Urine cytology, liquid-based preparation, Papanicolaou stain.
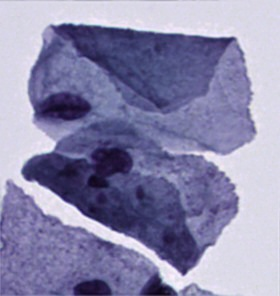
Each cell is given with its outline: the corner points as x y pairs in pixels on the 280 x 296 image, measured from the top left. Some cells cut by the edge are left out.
Superficial squamous epithelial cell at [45 27 42 51 30 73 28 94 37 127 70 152 83 154 106 146 147 138 172 152 229 154 252 142 256 137 256 125 250 113 252 88 243 50 234 37 136 32 126 28 74 24]
Superficial squamous epithelial cell at [23 165 22 174 26 179 40 183 104 226 138 238 181 274 188 274 198 264 202 252 216 242 238 211 238 196 231 180 210 161 192 154 168 152 158 142 118 120 102 120 88 124 78 132 62 138 52 152 38 154]
Cells identified: 2 superficial squamous cells.